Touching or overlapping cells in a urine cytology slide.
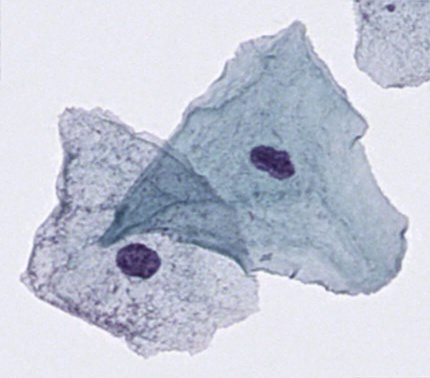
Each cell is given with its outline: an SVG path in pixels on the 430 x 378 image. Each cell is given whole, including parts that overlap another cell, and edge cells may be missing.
- d="M295 21L275 35L257 37L237 47L235 55L224 66L221 77L204 95L190 102L166 147L153 159L123 199L117 213L116 235H129L157 229L180 243L225 255L251 273H273L301 283L320 285L339 295H371L398 275L407 251L405 232L409 221L383 197L373 178L361 140L367 131L365 117L349 103L345 91L335 83L331 71L315 53L304 23Z": superficial squamous cell
- d="M67 110L59 121L63 147V165L55 185L59 202L35 232L29 263L21 277V283L45 303L117 337H123L134 352L145 359L165 351L198 354L208 347L217 330L243 321L259 309L257 273L249 258L247 245L233 209L215 193L207 179L196 172L184 156L155 136L133 130L111 111L101 107Z": superficial squamous cell
Cells identified: 2 superficial squamous cells.